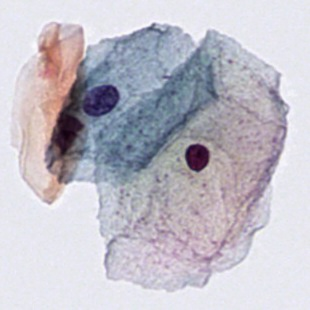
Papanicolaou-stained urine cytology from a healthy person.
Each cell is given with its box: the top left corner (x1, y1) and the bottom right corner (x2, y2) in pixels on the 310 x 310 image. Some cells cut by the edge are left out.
Superficial squamous cells: x1=11, y1=25, x2=217, y2=203; x1=95, y1=30, x2=289, y2=292
2 superficial squamous cells.